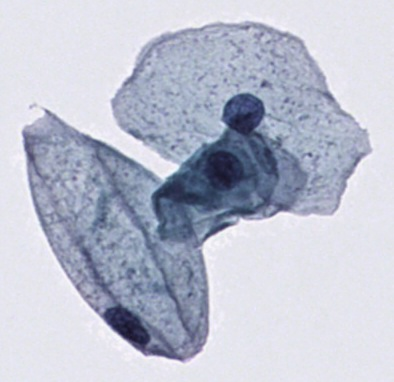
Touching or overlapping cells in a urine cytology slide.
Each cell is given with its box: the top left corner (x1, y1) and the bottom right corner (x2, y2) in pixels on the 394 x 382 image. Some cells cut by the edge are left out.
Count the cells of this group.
In this view: 3 superficial squamous cells.
Superficial squamous cells: x1=111, y1=21, x2=371, y2=219; x1=153, y1=129, x2=305, y2=245; x1=23, y1=113, x2=239, y2=361